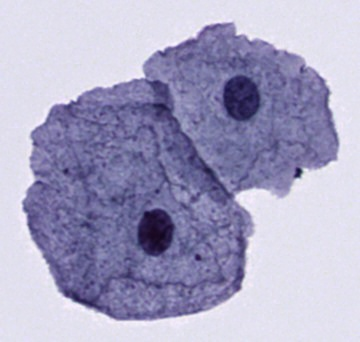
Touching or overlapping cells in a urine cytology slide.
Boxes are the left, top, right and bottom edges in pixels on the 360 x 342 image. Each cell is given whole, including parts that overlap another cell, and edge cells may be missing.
Superficial squamous cells: left=142, top=23, right=338, bottom=197; left=22, top=79, right=254, bottom=321
Cells identified: 2 superficial squamous cells.